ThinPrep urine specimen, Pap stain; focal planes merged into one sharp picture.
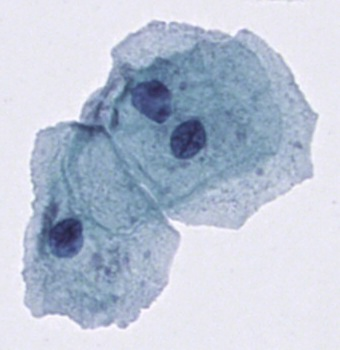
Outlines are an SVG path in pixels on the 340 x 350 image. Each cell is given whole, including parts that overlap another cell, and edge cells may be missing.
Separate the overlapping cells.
3 superficial squamous cells.
1. Superficial squamous cell: d="M149 23L142 30L122 39L113 49L114 67L107 83L89 98L82 109V120L78 125L80 135L87 141H107L125 174L143 185L160 211L174 221L239 229L260 205L311 178L314 167L310 157V145L318 119L317 113L300 93L294 77L279 54L249 30L242 29L234 35H228L215 29L205 31L187 23Z"
2. Superficial squamous cell: d="M256 52L232 40L204 42L164 55L141 67L124 68L123 84L108 113L107 121L98 125L78 127L69 138L71 147L64 161L69 195L81 216L95 231L110 239H120L130 235L141 223H164L181 207L245 175L277 154L283 135V115L279 105L271 98L269 78Z"
3. Superficial squamous cell: d="M46 127L36 136L30 159L34 210L24 233V302L36 317L66 315L86 329L105 325L126 329L166 289L172 259L180 243L179 232L165 218L154 197L141 184L105 130L97 125L64 121Z"